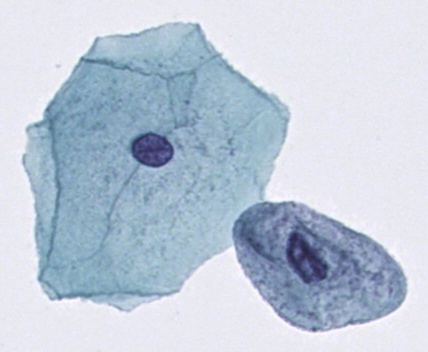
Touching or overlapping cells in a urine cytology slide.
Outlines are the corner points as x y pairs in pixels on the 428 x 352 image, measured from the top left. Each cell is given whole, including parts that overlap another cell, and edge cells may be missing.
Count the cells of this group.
2 superficial squamous cells.
Superficial squamous cell at [192 22 171 22 138 34 116 34 99 38 52 98 41 121 27 127 28 142 22 163 34 192 34 232 40 258 38 278 47 296 53 300 84 298 96 304 106 304 130 312 145 302 170 296 182 288 187 278 202 263 228 249 243 236 258 208 264 204 266 186 277 154 284 144 290 120 289 109 276 97 234 70 213 49 204 30]
Superficial squamous cell at [234 224 234 252 241 268 276 313 301 330 327 332 353 324 372 322 396 310 407 294 408 282 401 266 378 242 298 202 261 202 245 209]